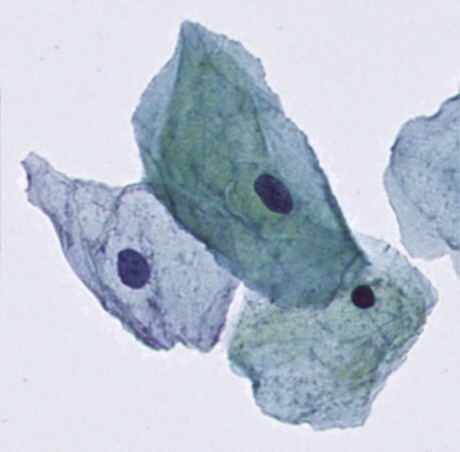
Urine cytology, liquid-based preparation, Papanicolaou stain.
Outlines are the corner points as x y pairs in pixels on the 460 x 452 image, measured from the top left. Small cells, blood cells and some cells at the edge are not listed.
Superficial squamous cell at [187 20 180 26 178 45 173 58 148 84 132 118 144 166 145 184 179 227 203 243 218 264 239 277 250 289 281 306 322 308 362 278 367 268 365 255 353 240 340 206 330 190 327 176 318 162 318 156 303 132 285 114 278 96 266 84 260 61 228 36 211 32 194 20]
Superficial squamous cell at [26 157 22 168 26 173 28 202 43 211 51 220 71 268 104 308 150 349 165 352 172 350 176 344 182 344 198 352 210 352 218 344 224 331 228 309 243 277 245 263 242 230 222 200 215 194 188 190 164 178 144 178 128 186 114 188 94 180 65 176 38 154]
Superficial squamous cell at [308 217 301 222 295 237 281 244 253 278 232 321 227 363 241 379 252 380 254 400 266 418 288 426 306 424 315 431 357 428 365 422 389 377 403 364 427 319 435 312 438 290 419 265 408 262 388 242 373 237 340 233 323 227 314 217]
In this view: 3 superficial squamous cells.